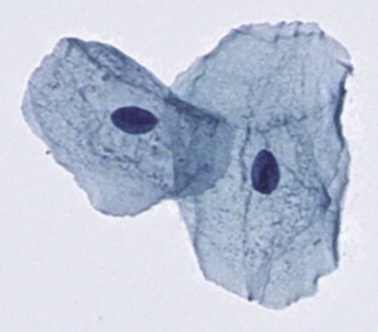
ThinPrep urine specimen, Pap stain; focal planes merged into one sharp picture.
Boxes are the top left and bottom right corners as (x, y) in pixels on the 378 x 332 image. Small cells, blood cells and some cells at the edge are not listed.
Superficial squamous cells: (21, 38), (235, 216); (163, 22), (353, 310)
In this view: 2 superficial squamous cells.